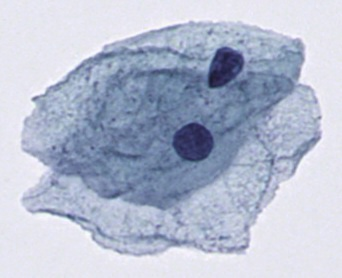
Papanicolaou-stained urine cytology from a healthy person.
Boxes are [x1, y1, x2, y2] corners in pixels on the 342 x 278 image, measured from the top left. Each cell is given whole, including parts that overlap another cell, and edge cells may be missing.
Superficial squamous cells: [20, 20, 308, 208]; [21, 71, 321, 255]
2 superficial squamous cells.